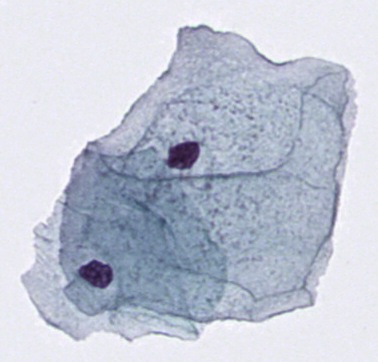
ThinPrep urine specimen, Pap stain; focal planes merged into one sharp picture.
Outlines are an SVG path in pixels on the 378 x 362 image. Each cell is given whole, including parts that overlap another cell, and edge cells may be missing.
1. Superficial squamous epithelial cell: d="M184 27L178 31L173 59L157 83L133 103L113 133L90 142L73 163L71 178L55 216L61 265L69 278L115 301L185 313L202 323L216 319L258 323L282 313L310 307L317 298L318 281L333 253L331 235L347 167L349 137L357 117V90L353 75L344 67L317 57H305L287 63H271L237 33H221L205 25Z"
2. Superficial squamous epithelial cell: d="M36 226L33 231L35 261L21 282L41 317L71 338L82 341L93 333L103 331L115 333L131 341L145 335H167L185 341H197L201 335V326L216 319L227 276L223 249L213 239L205 219L184 200L173 197L166 204L158 203L157 197L161 190L158 183L138 177L101 175L91 180L78 197L63 196L57 202L53 217Z"
Cells identified: 2 superficial squamous cells.